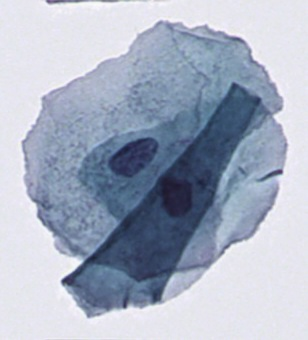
Papanicolaou-stained urine cytology from a healthy person.
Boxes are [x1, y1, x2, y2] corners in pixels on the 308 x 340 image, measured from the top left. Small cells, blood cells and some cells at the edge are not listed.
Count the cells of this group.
2 superficial squamous cells.
Superficial squamous cells: [22, 22, 284, 266]; [62, 81, 288, 320]